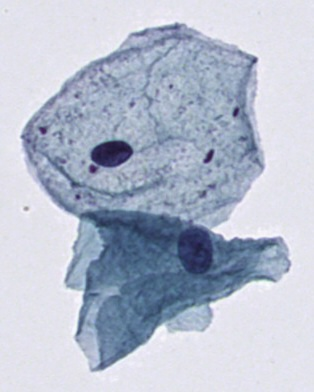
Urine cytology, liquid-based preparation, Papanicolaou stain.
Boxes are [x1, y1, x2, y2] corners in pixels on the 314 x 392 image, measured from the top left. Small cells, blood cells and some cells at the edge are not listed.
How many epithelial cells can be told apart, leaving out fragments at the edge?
2 superficial squamous cells.
1. Superficial squamous cell: [21, 24, 265, 244]
2. Superficial squamous cell: [65, 210, 291, 372]